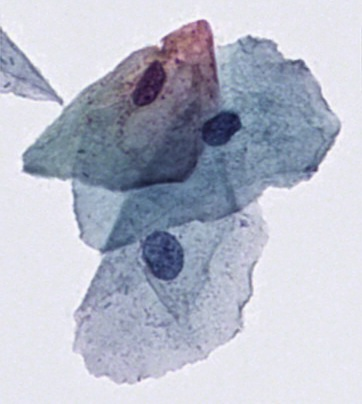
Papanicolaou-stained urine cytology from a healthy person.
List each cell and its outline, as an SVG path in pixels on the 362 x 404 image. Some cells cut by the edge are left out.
Superficial squamous cell at d="M209 23L205 20L191 22L169 33L159 44L133 53L115 70L81 91L56 121L27 148L21 160L24 170L32 176L71 180L107 192H130L155 182H176L188 177L203 150V128L221 104V84L213 53V31Z"
Superficial squamous cell at d="M342 116L315 84L305 63L288 55L269 40L246 37L209 45L133 90L116 95L87 110L75 160L73 186L76 226L80 240L92 252L108 253L129 243L166 234L183 236L223 224L254 208L257 197L267 189L299 191L322 167L343 128Z"
Superficial squamous cell at d="M257 202L242 199L225 180L208 172H197L182 182H147L123 194L114 222L101 246L103 256L84 300L75 312L73 350L82 356L87 370L95 376L110 378L118 384H136L141 380L178 370L185 364L203 360L216 347L235 338L243 326V310L253 296V268L267 240V227Z"
Cells identified: 3 superficial squamous cells.